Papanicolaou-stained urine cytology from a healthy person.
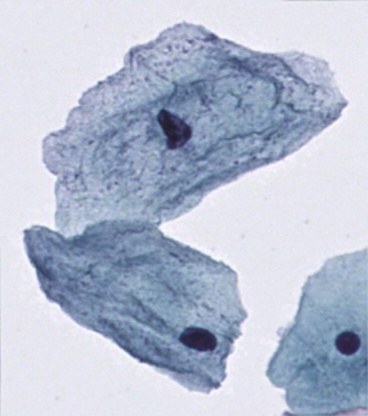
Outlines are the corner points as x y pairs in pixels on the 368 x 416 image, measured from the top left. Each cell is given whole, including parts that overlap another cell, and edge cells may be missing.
1. Superficial squamous cell: [329 66 322 58 296 50 279 54 254 52 218 38 198 24 186 22 166 28 147 44 131 48 125 56 123 66 116 73 90 88 80 98 78 106 67 117 64 128 42 140 43 162 58 179 54 190 56 230 88 251 96 254 114 254 129 237 190 211 214 188 252 170 282 160 332 124 342 113 346 98 337 89]
2. Superficial squamous cell: [24 232 24 248 36 269 40 287 49 299 64 308 72 320 84 328 105 335 134 358 146 362 189 390 210 394 222 386 228 356 246 320 246 312 240 300 238 276 231 267 186 244 176 242 154 226 138 222 98 222 72 238 66 238 44 226 32 226]
2 superficial squamous cells.